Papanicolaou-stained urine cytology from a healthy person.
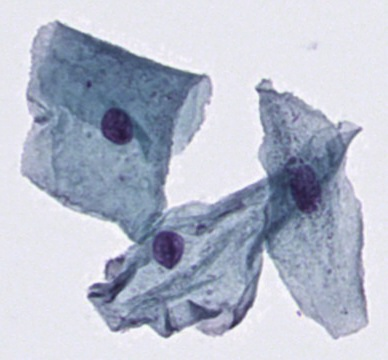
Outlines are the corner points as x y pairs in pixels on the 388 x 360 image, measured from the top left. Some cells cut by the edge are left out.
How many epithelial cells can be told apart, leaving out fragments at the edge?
3 superficial squamous cells.
- [50 22 38 31 32 46 32 69 26 98 34 123 24 144 20 172 26 180 74 212 118 224 127 237 135 242 142 242 156 230 168 208 164 185 172 154 187 147 204 121 206 106 212 94 212 82 206 74 194 74 163 66 64 24]: superficial squamous cell
- [263 82 259 85 258 92 264 139 260 144 258 158 266 170 270 185 264 234 266 249 302 314 322 324 329 335 345 338 364 329 368 322 362 262 364 218 361 204 346 177 347 149 362 132 362 126 350 120 333 124 322 112 304 104 300 98 286 92 276 92 270 83]: superficial squamous cell
- [288 196 272 181 262 180 228 194 213 204 192 200 170 208 142 240 124 253 109 259 104 266 104 278 92 285 86 296 113 332 150 326 160 335 169 336 194 326 208 336 220 336 241 323 254 304 267 240 292 212]: superficial squamous cell